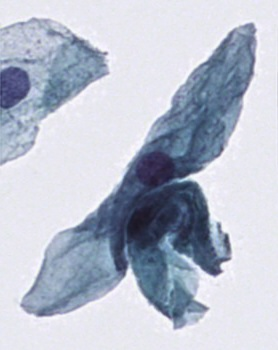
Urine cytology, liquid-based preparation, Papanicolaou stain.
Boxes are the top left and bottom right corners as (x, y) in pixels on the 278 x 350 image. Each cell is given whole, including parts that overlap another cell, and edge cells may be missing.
1. Superficial squamous epithelial cell: (0, 19), (109, 161)
2. Superficial squamous epithelial cell: (22, 22), (256, 319)
3. Superficial squamous epithelial cell: (127, 181), (233, 331)
3 superficial squamous cells.